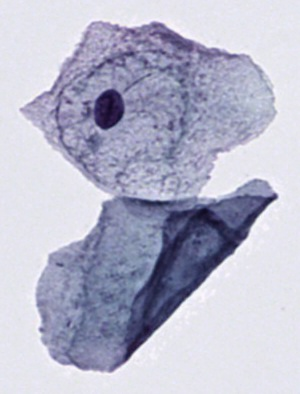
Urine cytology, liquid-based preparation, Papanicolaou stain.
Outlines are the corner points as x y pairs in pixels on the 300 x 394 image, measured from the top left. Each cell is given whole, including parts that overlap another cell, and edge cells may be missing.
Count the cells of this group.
Cells identified: 2 superficial squamous cells.
- [90 23 73 54 64 61 54 87 24 106 21 114 32 121 51 146 75 165 88 181 116 200 138 211 146 211 156 206 170 209 191 206 210 179 218 155 256 139 274 121 274 89 268 75 247 55 211 49 186 40 158 21 139 27 118 27 104 21]: superficial squamous cell
- [275 191 264 180 254 179 234 194 218 201 198 198 171 203 148 201 138 197 112 197 106 200 97 225 84 239 56 250 48 257 48 264 36 286 40 339 50 356 62 365 74 365 86 371 112 373 121 368 130 355 177 310 181 302 193 294 224 259 235 252 260 213 276 200]: superficial squamous cell